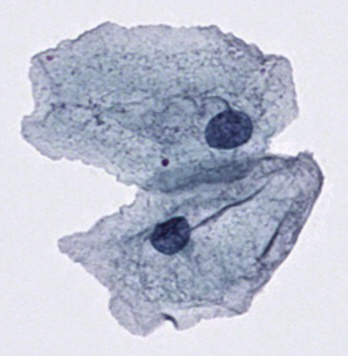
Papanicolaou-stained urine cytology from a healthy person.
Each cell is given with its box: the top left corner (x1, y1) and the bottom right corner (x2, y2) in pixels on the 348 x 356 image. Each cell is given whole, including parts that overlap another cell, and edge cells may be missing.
Superficial squamous cells: x1=20, y1=22, x2=298, y2=192; x1=58, y1=152, x2=324, y2=336
2 superficial squamous cells.